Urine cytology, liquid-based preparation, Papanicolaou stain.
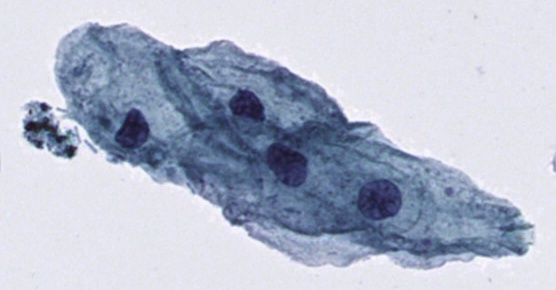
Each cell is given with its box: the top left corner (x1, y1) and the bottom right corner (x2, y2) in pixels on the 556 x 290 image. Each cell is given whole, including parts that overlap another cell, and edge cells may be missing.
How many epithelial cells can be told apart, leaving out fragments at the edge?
Cells identified: 3 superficial squamous cells.
Superficial squamous cells: x1=54, y1=23, x2=261, y2=205; x1=154, y1=39, x2=395, y2=265; x1=224, y1=120, x2=536, y2=269